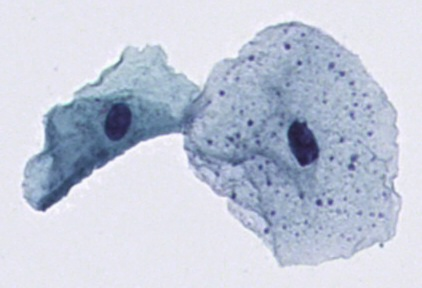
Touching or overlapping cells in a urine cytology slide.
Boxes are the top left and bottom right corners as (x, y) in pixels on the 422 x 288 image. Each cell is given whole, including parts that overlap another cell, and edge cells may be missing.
Superficial squamous cells: (21, 46), (205, 212); (183, 22), (401, 266)
In this view: 2 superficial squamous cells.